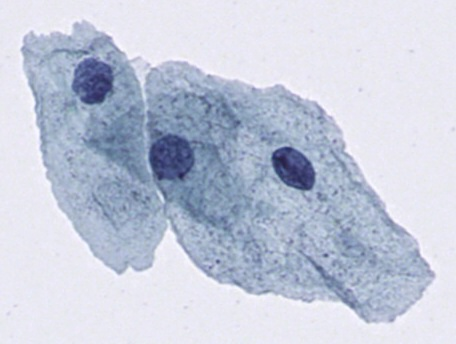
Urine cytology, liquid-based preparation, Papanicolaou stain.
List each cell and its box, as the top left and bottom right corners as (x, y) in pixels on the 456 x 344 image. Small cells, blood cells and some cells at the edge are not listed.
1. Superficial squamous epithelial cell: (22, 20), (168, 272)
2. Superficial squamous epithelial cell: (142, 60), (436, 324)
2 superficial squamous cells.